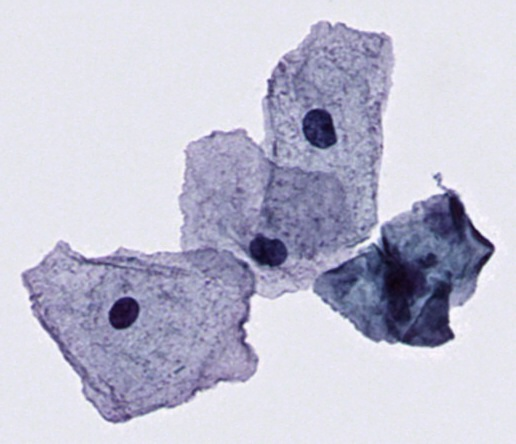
Urine cytology, liquid-based preparation, Papanicolaou stain.
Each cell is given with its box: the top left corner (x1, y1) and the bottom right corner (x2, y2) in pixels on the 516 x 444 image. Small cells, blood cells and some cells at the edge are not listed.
Superficial squamous cells: x1=262, y1=20, x2=394, y2=254; x1=178, y1=128, x2=374, y2=298; x1=376, y1=190, x2=494, y2=348; x1=312, y1=244, x2=454, y2=346; x1=22, y1=242, x2=258, y2=424
In this view: 5 superficial squamous cells.